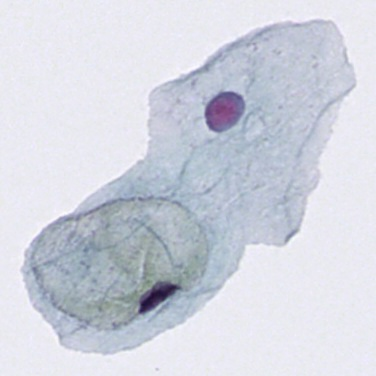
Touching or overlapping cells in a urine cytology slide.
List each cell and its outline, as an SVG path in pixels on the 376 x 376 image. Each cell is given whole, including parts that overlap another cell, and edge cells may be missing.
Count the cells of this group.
2 superficial squamous cells.
1. Superficial squamous epithelial cell: d="M332 22H316L303 17H280L259 32L224 47L212 60L189 76L163 85L153 92L143 116V140L151 158V183L158 202L167 211L188 225L223 235L236 245L249 243L248 245L277 246L286 244L300 228V220L317 187L319 169L339 113L357 87L351 62L344 51L342 33Z"
2. Superficial squamous epithelial cell: d="M236 200L172 161L158 156L143 157L72 206L23 256L21 277L35 306L48 321L62 346L72 352L87 355L127 354L157 341L196 314L241 268L245 256L247 231L243 213Z"